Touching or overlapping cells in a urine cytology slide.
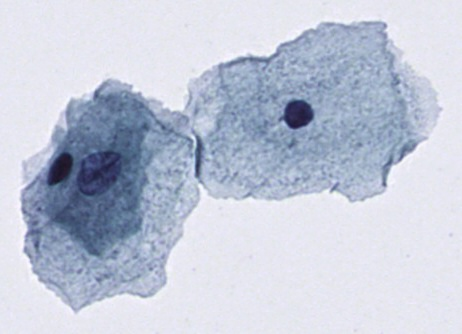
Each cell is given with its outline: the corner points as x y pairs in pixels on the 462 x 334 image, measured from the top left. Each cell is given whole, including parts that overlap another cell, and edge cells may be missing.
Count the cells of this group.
Cells identified: 3 superficial squamous cells.
- [435 90 427 79 413 71 403 60 400 51 389 41 384 22 358 21 349 25 317 25 295 40 282 44 269 57 237 57 215 65 189 83 185 111 197 141 197 179 203 189 217 199 255 197 265 201 277 201 295 195 311 195 325 191 337 191 351 201 364 201 375 197 387 189 387 176 392 166 410 154 431 133 439 117]: superficial squamous cell
- [129 82 102 83 96 87 93 98 88 102 77 96 68 98 65 109 66 131 53 129 52 148 42 170 40 196 46 213 91 256 100 256 113 245 135 235 142 225 139 195 147 182 146 170 149 166 149 154 143 145 149 129 149 111 141 91]: superficial squamous cell
- [120 83 104 82 67 108 59 116 56 127 45 144 31 158 22 162 21 203 28 229 24 239 27 259 41 284 62 299 73 314 100 299 123 294 144 300 163 288 166 284 167 256 170 249 183 239 185 216 199 201 197 181 202 146 200 137 187 116 164 109 153 99 137 96 130 87]: superficial squamous cell